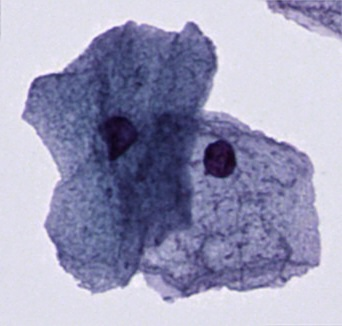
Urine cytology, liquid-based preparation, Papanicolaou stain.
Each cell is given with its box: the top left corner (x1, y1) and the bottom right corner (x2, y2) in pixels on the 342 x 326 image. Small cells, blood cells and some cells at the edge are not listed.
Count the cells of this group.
In this view: 3 superficial squamous cells.
- x1=21, y1=21, x2=217, y2=247: superficial squamous cell
- x1=45, y1=105, x2=202, y2=292: superficial squamous cell
- x1=117, y1=107, x2=321, y2=303: superficial squamous cell